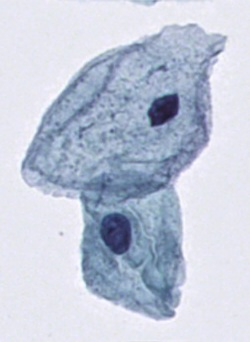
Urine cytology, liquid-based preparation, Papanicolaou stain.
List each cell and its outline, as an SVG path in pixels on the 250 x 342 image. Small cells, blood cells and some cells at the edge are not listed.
- d="M227 39L222 35L209 34L193 23L169 25L153 36L107 50L87 62L45 111L21 166L25 183L53 197L108 205L143 197L165 185H171L209 143L213 127L209 79Z": superficial squamous cell
- d="M105 171L91 179L80 194L84 213L81 252L84 285L111 306L166 322L177 312L181 303V289L187 276L182 252L183 216L179 196L169 183L157 181L139 170Z": superficial squamous cell
In this view: 2 superficial squamous cells.